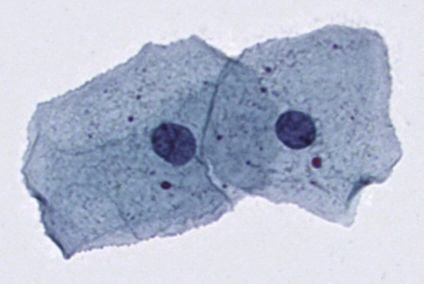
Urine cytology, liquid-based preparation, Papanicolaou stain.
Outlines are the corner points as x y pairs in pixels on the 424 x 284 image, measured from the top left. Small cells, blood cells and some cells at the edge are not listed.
Superficial squamous epithelial cell at [246 48 239 57 228 60 223 66 208 109 202 133 202 154 218 182 241 194 266 196 273 202 294 203 326 221 350 226 356 217 356 206 362 188 385 182 402 158 402 146 390 120 392 76 384 38 366 28 332 24 301 36 272 38]
Superficial squamous epithelial cell at [258 76 248 66 230 59 200 37 190 36 171 44 152 42 126 63 92 78 71 92 41 103 28 124 28 146 22 162 22 179 26 190 40 205 42 225 60 252 70 258 86 250 124 246 154 236 183 234 191 228 216 222 247 194 262 193 269 182 272 162 280 149 280 140 274 132 274 109]
Cells identified: 2 superficial squamous cells.